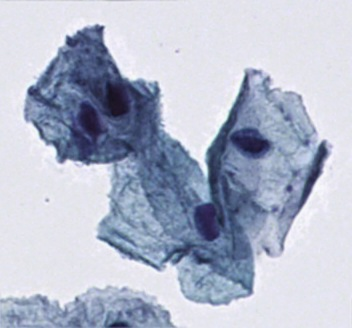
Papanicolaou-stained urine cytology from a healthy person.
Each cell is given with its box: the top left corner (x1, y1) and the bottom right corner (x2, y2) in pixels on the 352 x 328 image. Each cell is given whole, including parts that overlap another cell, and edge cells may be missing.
Superficial squamous epithelial cell at x1=24, y1=24, x2=162, y2=164
Superficial squamous epithelial cell at x1=206, y1=68, x2=332, y2=258
Superficial squamous epithelial cell at x1=96, y1=122, x2=264, y2=306
Cells identified: 3 superficial squamous cells.